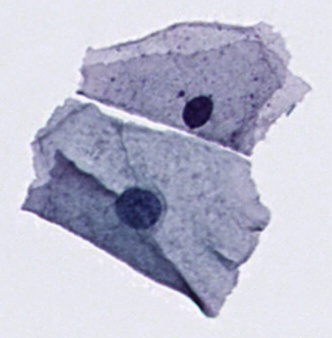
Touching or overlapping cells in a urine cytology slide.
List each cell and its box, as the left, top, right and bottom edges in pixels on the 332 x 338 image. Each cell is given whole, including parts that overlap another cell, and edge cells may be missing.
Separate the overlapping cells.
2 superficial squamous cells.
Superficial squamous cells: left=80, top=21, right=310, bottom=155; left=22, top=99, right=272, bottom=317